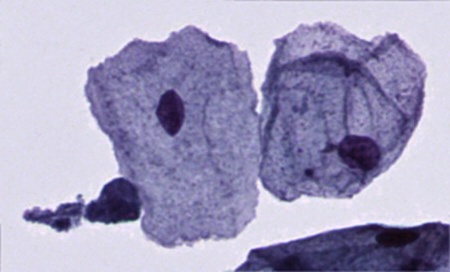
ThinPrep urine specimen, Pap stain; focal planes merged into one sharp picture.
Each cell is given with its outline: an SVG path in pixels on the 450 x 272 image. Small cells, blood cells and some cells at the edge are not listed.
1. Superficial squamous epithelial cell: d="M397 35L390 32L375 39L359 40L338 24L316 22L303 24L275 41V52L261 91L263 156L260 175L264 188L276 199L291 204L303 196L338 200L353 198L401 156L423 111L427 70L423 60Z"
2. Superficial squamous epithelial cell: d="M197 26H186L173 32L163 42L133 40L119 54L91 68L85 80V96L93 118L112 141L122 174L134 182L139 190L143 208L141 228L149 240L165 248H178L203 240H231L251 222L259 200L257 180L265 157L263 120L257 112V94L253 86L251 61L247 53L235 44L207 36Z"
3. Urothelial cell: d="M139 188L125 178L107 182L98 197L83 208L84 218L93 224L135 222L141 214Z"
Cells identified: 2 superficial squamous cells and 1 urothelial cell.